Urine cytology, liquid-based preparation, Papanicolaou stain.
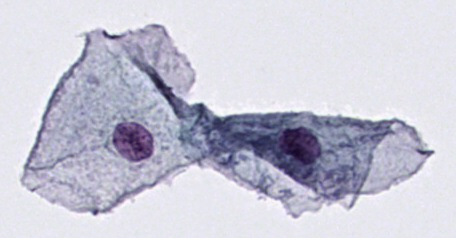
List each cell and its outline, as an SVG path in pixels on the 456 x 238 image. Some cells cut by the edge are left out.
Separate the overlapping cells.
In this view: 2 superficial squamous cells.
- d="M163 26L153 24L120 35L94 29L86 35V46L80 59L63 74L46 105L37 139L22 171L20 181L25 189L68 210L103 215L114 211L118 205L146 189L170 181L201 161L206 152V126L211 112L204 105L186 103V95L196 80V74L190 61L174 47Z": superficial squamous cell
- d="M186 125V144L195 164L214 169L234 183L280 202L286 213L294 219L319 211L327 205L350 209L359 195H376L406 181L434 154L415 128L398 119L364 121L336 115L321 117L308 111L217 117L208 107L194 105Z": superficial squamous cell